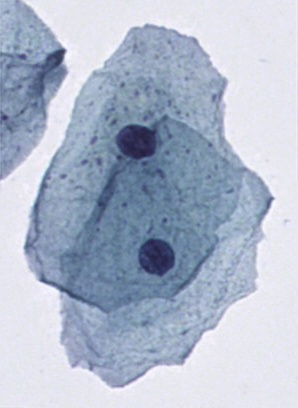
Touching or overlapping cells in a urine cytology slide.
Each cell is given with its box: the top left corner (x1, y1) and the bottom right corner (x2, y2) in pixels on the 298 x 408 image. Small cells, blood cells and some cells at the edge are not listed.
- x1=25, y1=24, x2=249, y2=310: superficial squamous cell
- x1=57, y1=120, x2=273, y2=388: superficial squamous cell
Cells identified: 2 superficial squamous cells.